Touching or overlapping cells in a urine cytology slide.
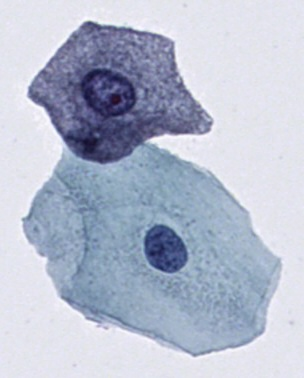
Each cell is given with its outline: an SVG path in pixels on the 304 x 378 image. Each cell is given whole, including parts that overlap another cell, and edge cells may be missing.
Superficial squamous cell at d="M28 88L29 97L45 108L68 149L84 160L94 163H117L131 154L138 145L158 135H204L214 125L212 117L191 96L180 79L174 43L164 35L129 27H110L92 21L84 22L56 51Z"
Superficial squamous cell at d="M68 147L54 167L52 177L39 189L31 209L22 221L25 237L35 250L46 257L48 274L52 277L58 294L68 305L102 327H122L170 349L191 355H207L239 347L264 333L268 305L278 287L282 264L253 232L250 216L245 208L208 169L179 159L157 145L132 143L121 135H103Z"
In this view: 2 superficial squamous cells.